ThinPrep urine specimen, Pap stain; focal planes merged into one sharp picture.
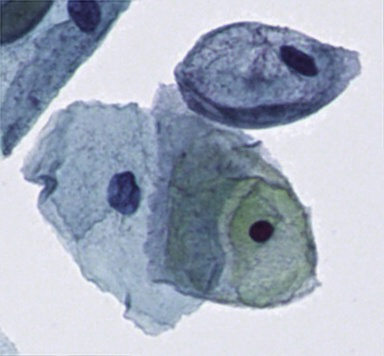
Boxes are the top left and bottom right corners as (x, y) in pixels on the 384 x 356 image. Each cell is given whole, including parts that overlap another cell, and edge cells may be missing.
1. Superficial squamous epithelial cell: (174, 22), (362, 130)
2. Superficial squamous epithelial cell: (22, 84), (237, 336)
3. Superficial squamous epithelial cell: (146, 84), (320, 310)
In this view: 3 superficial squamous cells.